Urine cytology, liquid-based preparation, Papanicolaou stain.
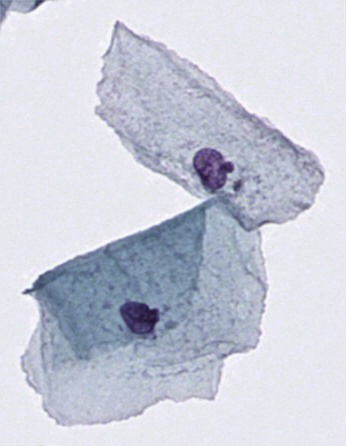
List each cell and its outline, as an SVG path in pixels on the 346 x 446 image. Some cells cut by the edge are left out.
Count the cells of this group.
In this view: 2 superficial squamous cells.
- d="M114 25L113 39L103 57V72L97 83L99 102L95 113L115 131L140 164L169 178L195 197H210L223 202L247 229H259L267 223H285L309 209L325 180L321 163L313 151L289 140L265 118L243 109L235 97L216 80L163 44L137 35L122 21Z": superficial squamous epithelial cell
- d="M229 199L216 197L173 219L117 239L91 253L74 257L36 280L31 293L41 309V319L19 363L29 387L41 395L43 409L50 418L61 425H104L122 419H133L159 401H212L217 397L224 360L230 355L249 353L260 343L261 319L267 297V275L259 229L245 223Z": superficial squamous epithelial cell